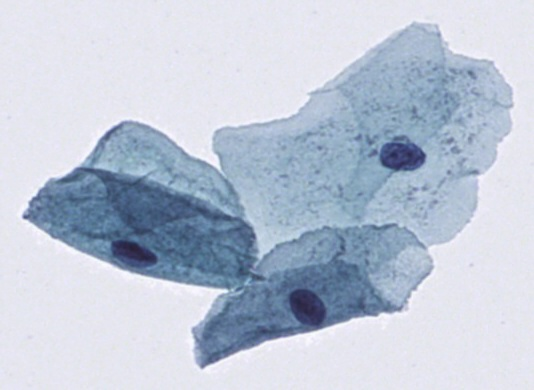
ThinPrep urine specimen, Pap stain; focal planes merged into one sharp picture.
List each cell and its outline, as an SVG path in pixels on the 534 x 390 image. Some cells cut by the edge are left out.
1. Superficial squamous epithelial cell: d="M495 65L481 58H467L453 52L436 26L418 24L407 27L376 45L318 89L309 92L308 104L300 111L259 125L220 128L214 141L213 152L219 155L227 174L229 190L237 201L239 219L253 233V242L242 266L244 287L267 291L279 299L293 301L357 282L366 276L375 277L387 273L396 255L402 251L438 247L454 240L474 217L475 179L488 173L497 157L498 146L510 132L509 116L513 101Z"
2. Superficial squamous epithelial cell: d="M23 211L26 220L53 238L93 257L109 261L121 269L211 289L232 291L243 287L253 275L261 251L256 233L244 217L239 197L229 181L211 164L187 154L157 129L135 121H123L105 133L83 166L67 175L47 181Z"
3. Superficial squamous epithelial cell: d="M433 260L412 235L397 227H362L349 231L319 229L303 234L293 241L269 249L258 263L255 275L248 284L215 299L205 318L194 327L193 359L198 366L208 367L266 341L317 331L358 317H375L383 313L404 311L414 288L433 270Z"
3 superficial squamous cells.